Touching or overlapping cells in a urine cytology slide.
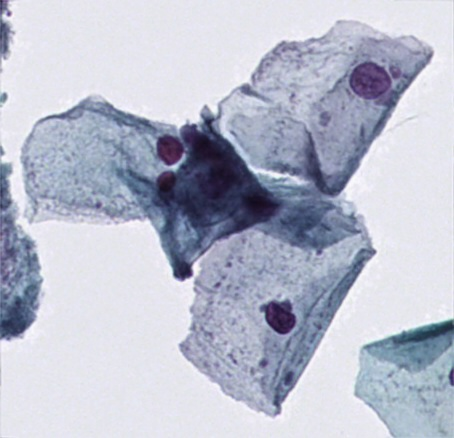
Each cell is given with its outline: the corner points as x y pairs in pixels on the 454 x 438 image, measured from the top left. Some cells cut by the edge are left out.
1. Superficial squamous cell: [430 45 412 35 387 37 371 26 351 19 337 21 319 37 303 41 281 41 262 58 249 83 237 87 221 102 219 114 223 119 225 133 253 168 298 177 311 183 327 197 339 197 363 161 371 143 388 123 408 86 432 61 433 49]
2. Superficial squamous cell: [185 130 118 111 98 95 83 99 79 105 60 115 45 117 35 125 21 151 23 184 29 199 25 209 27 219 33 223 64 221 92 225 128 223 139 219 153 221 175 200 177 175 173 169 185 157]
3. Superficial squamous cell: [204 123 179 129 179 135 189 151 176 173 168 171 158 178 157 207 151 218 173 268 173 274 180 281 188 280 194 263 217 237 228 231 252 226 265 213 265 196 254 174 216 129]
4. Superficial squamous cell: [240 168 243 191 241 224 252 233 296 250 311 250 316 245 319 248 351 244 357 240 361 218 355 203 346 192 315 187 285 174 255 166]
5. Superficial squamous cell: [315 193 289 206 272 208 259 221 245 209 240 210 221 226 219 235 201 259 199 271 193 279 195 298 191 307 191 329 179 346 182 353 200 372 215 381 225 395 268 416 276 417 280 414 282 404 311 361 349 287 374 255 375 249 365 220 354 206 340 199 328 199]
In this view: 5 superficial squamous cells.